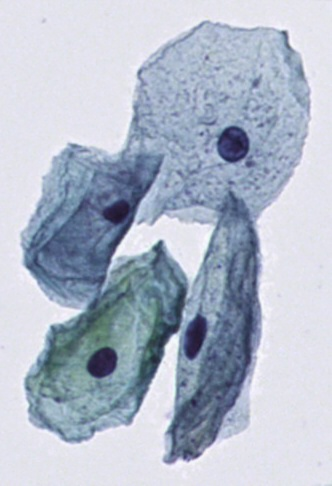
Touching or overlapping cells in a urine cytology slide.
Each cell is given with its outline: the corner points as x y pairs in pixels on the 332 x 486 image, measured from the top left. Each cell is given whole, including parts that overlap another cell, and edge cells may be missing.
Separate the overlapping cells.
In this view: 4 superficial squamous cells.
Superficial squamous epithelial cell at [286 32 269 27 241 29 206 21 174 38 147 58 138 72 132 100 132 123 121 154 127 190 136 205 140 222 152 224 162 217 170 217 182 223 241 227 252 223 286 187 302 158 310 121 310 89 304 77 302 57 290 46]
Superficial squamous epithelial cell at [156 157 139 157 126 153 111 155 103 149 78 143 65 146 56 155 42 181 42 197 36 211 20 235 26 268 53 302 72 309 84 309 100 295 106 286 108 267 114 253 129 231 136 209 158 171 160 162]
Superficial squamous epithelial cell at [238 199 228 200 218 214 216 229 198 275 181 306 174 417 164 441 164 463 190 461 201 456 218 438 232 436 244 430 250 419 250 385 262 340 262 311 258 297 262 276 262 254 252 216 244 203]
Superficial squamous epithelial cell at [163 241 157 241 142 255 118 257 98 297 80 314 49 329 44 349 24 379 28 416 34 426 52 431 70 443 83 443 104 429 132 423 159 371 166 344 180 329 188 293 188 277 173 260]